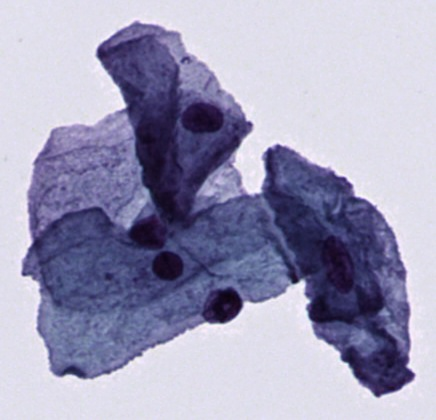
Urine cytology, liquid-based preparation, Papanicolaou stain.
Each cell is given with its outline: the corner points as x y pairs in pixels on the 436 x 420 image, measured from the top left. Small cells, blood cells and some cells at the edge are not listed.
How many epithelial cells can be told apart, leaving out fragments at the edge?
Cells identified: 4 superficial squamous cells.
- [130 24 100 44 96 56 120 86 126 100 126 116 134 133 136 157 152 202 169 223 180 226 194 213 206 182 222 167 232 163 235 152 252 126 237 102 223 89 208 66 190 54 176 32 153 24]: superficial squamous epithelial cell
- [199 101 173 91 133 100 108 118 91 124 84 121 72 122 43 135 37 142 32 168 29 222 41 262 41 285 57 303 76 308 141 304 203 274 244 261 278 237 276 229 252 209 243 179 230 155 228 142]: superficial squamous epithelial cell
- [269 148 262 158 262 197 273 212 274 220 290 248 296 274 304 280 304 291 308 300 306 310 314 332 320 340 336 348 353 371 356 380 374 396 387 396 404 388 416 375 408 368 410 304 406 294 406 268 398 252 392 228 374 205 354 196 348 181 323 166 309 162 294 150 284 146]: superficial squamous epithelial cell
- [341 248 320 211 282 193 269 193 219 203 192 217 162 213 129 222 117 222 113 217 98 218 84 209 68 212 50 221 31 241 22 257 20 268 22 278 37 282 40 287 41 306 36 329 38 343 49 373 57 379 78 381 115 374 136 357 151 354 155 349 171 344 208 318 213 319 234 305 264 303 284 297 307 279 335 265 341 257]: superficial squamous epithelial cell